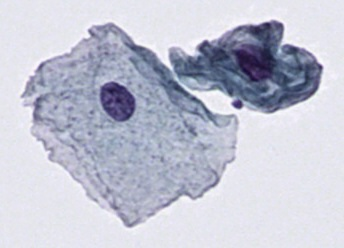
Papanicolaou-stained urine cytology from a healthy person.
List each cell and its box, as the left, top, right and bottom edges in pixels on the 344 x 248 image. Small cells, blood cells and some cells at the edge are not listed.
1. Superficial squamous cell: left=168, top=20, right=324, bottom=112
2. Superficial squamous cell: left=22, top=23, right=238, bottom=226
In this view: 2 superficial squamous cells.